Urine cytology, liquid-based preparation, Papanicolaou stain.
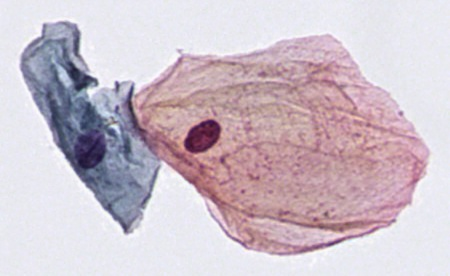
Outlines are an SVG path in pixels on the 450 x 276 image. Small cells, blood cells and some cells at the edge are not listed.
- d="M44 23L40 34L23 50L20 59L21 77L29 99L49 129L56 149L78 172L103 207L130 234L148 202L162 166L163 145L136 123L130 111V99L136 88L131 79L122 80L95 94L89 93L98 78L84 66L81 58L80 23L72 20Z": superficial squamous epithelial cell
- d="M333 36L319 34L283 40L267 49L237 56L185 54L135 92L131 87L122 89L125 103L123 125L128 135L138 140L147 152L187 178L206 201L209 213L221 230L231 240L250 250L275 256L311 254L386 228L397 220L399 212L412 201L416 185L427 174L429 150L414 126L385 90L373 86L364 78L353 56Z": superficial squamous epithelial cell
Cells identified: 2 superficial squamous cells.